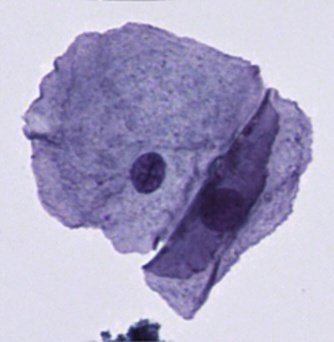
Papanicolaou-stained urine cytology from a healthy person.
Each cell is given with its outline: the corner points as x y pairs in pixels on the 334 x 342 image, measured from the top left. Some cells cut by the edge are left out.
- [129 23 101 33 87 31 72 42 68 50 57 58 52 72 43 77 39 95 23 117 23 133 31 143 31 169 37 183 39 202 47 213 71 229 96 227 107 235 119 253 151 253 156 246 177 233 182 222 195 211 203 193 220 182 237 163 262 166 274 137 275 119 271 94 255 64 221 53 188 37 173 35 165 29 143 23]: superficial squamous cell
- [273 89 265 91 259 107 230 147 210 164 204 185 173 234 143 269 143 277 150 288 162 296 174 312 185 319 196 316 212 289 247 249 273 233 290 215 299 191 301 176 313 159 313 127 309 117 296 104]: superficial squamous cell
2 superficial squamous cells.